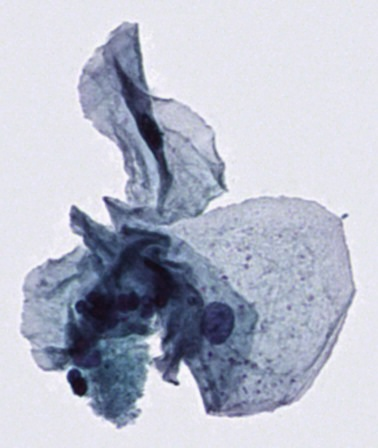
Urine cytology, liquid-based preparation, Papanicolaou stain.
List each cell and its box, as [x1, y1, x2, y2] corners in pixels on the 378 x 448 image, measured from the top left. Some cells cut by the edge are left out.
Superficial squamous cells: [79, 22, 225, 226]; [119, 196, 355, 418]
In this view: 2 superficial squamous cells.